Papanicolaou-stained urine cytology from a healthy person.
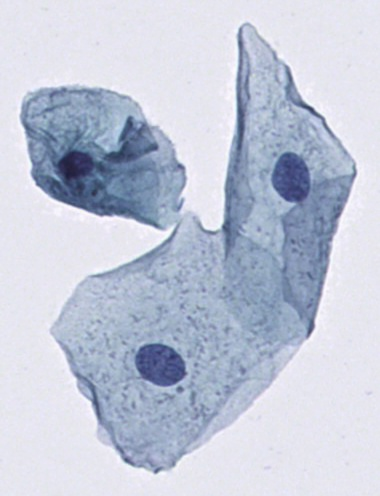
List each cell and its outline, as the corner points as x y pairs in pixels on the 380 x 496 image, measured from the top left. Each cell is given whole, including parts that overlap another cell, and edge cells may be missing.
1. Superficial squamous cell: [24 96 20 118 26 131 28 155 32 160 32 176 43 191 64 204 92 212 96 216 130 218 158 230 170 230 178 222 182 212 186 170 179 162 169 138 163 131 149 125 142 114 142 108 132 98 90 86 48 86]
2. Superficial squamous cell: [245 22 238 32 238 121 230 146 224 181 222 232 226 246 226 299 233 316 247 329 270 338 300 342 314 328 332 243 356 178 356 166 352 156 331 132 323 117 300 98 290 68 278 60 255 28]
3. Superficial squamous cell: [194 212 184 213 165 241 138 259 84 278 76 286 50 329 51 335 66 354 79 390 94 406 98 420 98 439 114 448 128 465 150 472 166 472 172 469 186 452 194 451 236 420 270 386 314 329 313 319 290 302 286 276 273 253 230 228 223 228 218 232 209 230]
In this view: 3 superficial squamous cells.